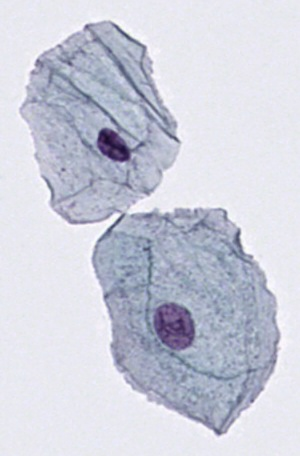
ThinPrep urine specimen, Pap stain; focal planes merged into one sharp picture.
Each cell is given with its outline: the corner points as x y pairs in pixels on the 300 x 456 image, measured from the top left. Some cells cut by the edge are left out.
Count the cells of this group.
In this view: 2 superficial squamous cells.
Superficial squamous cell at [108 20 91 23 58 46 39 55 28 78 28 94 20 108 20 116 28 122 32 132 40 172 50 190 50 207 72 224 103 222 114 214 121 214 154 192 161 183 165 170 176 160 180 149 176 121 163 104 154 84 152 64 146 46]
Superficial squamous cell at [120 216 98 238 92 252 94 272 101 282 104 302 112 318 114 365 129 385 151 402 196 420 217 434 224 434 241 412 258 398 273 374 280 344 280 332 276 323 276 296 268 290 266 276 259 264 243 248 239 228 222 209 178 208 168 212 149 210]